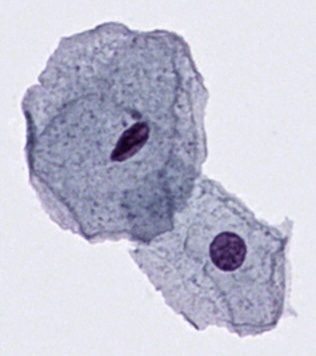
Urine cytology, liquid-based preparation, Papanicolaou stain.
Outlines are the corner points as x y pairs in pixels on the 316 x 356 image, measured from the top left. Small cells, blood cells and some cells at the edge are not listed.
- [108 22 91 30 66 36 51 56 37 83 24 93 24 156 32 188 57 225 78 232 92 244 124 238 142 244 152 241 171 227 200 178 201 166 208 156 208 144 204 134 204 112 208 104 208 92 195 68 190 48 181 36 167 30 132 32 122 24]: superficial squamous epithelial cell
- [131 181 125 188 122 198 122 234 133 241 130 248 131 256 161 292 167 304 197 330 220 326 238 336 257 336 273 329 282 316 290 285 288 245 294 228 291 220 269 224 256 218 240 198 223 189 216 181 202 176 196 168 190 168 181 162 170 163 156 172 142 174]: superficial squamous epithelial cell
Cells identified: 2 superficial squamous cells.